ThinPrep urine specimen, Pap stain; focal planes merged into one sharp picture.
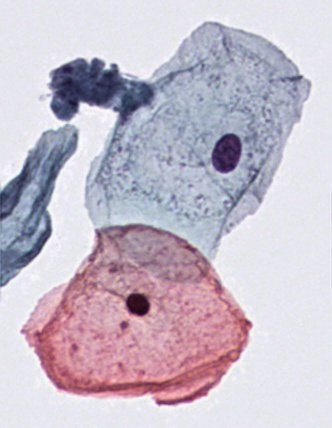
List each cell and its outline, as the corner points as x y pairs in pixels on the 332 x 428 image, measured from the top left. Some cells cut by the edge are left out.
Superficial squamous epithelial cell at [218 22 206 22 182 42 174 57 156 70 142 91 121 110 103 152 90 166 84 201 91 221 98 226 98 232 116 244 124 256 136 265 176 282 194 282 203 277 210 268 210 259 216 254 223 236 260 208 282 159 288 134 299 120 304 100 312 88 310 80 298 72 296 65 280 49 256 34 237 28 226 28]
Superficial squamous epithelial cell at [98 228 91 253 83 259 69 282 45 293 21 328 25 341 38 356 45 374 56 388 74 396 129 400 148 396 160 406 179 406 206 398 248 346 252 330 249 318 224 286 210 260 192 243 176 233 141 222]
In this view: 2 superficial squamous cells.